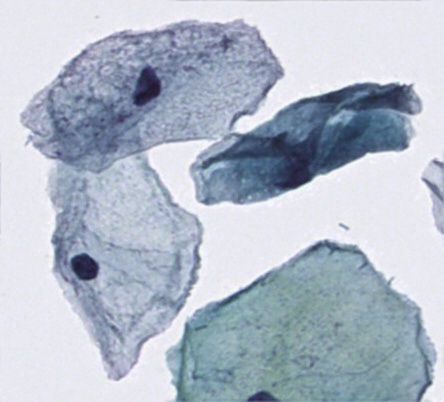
Urine cytology, liquid-based preparation, Papanicolaou stain.
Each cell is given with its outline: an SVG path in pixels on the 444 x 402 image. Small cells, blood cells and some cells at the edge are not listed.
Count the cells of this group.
4 superficial squamous cells.
- d="M282 65L268 49L258 29L244 21L202 23L190 19L150 31H118L88 45L75 56L57 78L32 99L20 119L22 124L32 131V142L44 156L81 169L100 171L121 157L160 143L195 139L211 141L226 136L233 131L241 117L251 115L261 105L273 84L282 77Z": superficial squamous epithelial cell
- d="M421 101L406 85L356 83L332 93L301 99L250 134H229L204 149L190 167V175L196 183V199L204 205H215L224 201L249 205L298 189L312 178L338 169L366 154L402 151L414 138V127L410 119L421 111Z": superficial squamous epithelial cell
- d="M56 86L48 98V114L54 134V155L47 186V196L55 215L52 241L55 250V281L69 301L76 318L98 348L108 378L117 382L130 373L146 340L161 333L174 322L198 276L202 226L192 211L172 200L160 176L149 166L144 147L137 135L133 114L125 104L111 98L96 97L74 87Z": superficial squamous epithelial cell
- d="M436 351L426 333L422 311L418 305L389 286L359 248L334 241H318L232 296L213 301L193 312L185 325L180 343L166 353V361L172 373L176 395L184 401H418L425 396L434 382Z": superficial squamous epithelial cell